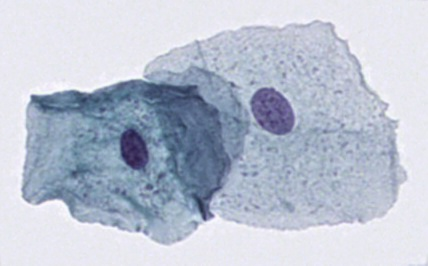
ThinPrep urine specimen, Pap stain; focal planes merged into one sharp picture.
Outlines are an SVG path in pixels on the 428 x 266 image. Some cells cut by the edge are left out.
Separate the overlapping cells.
2 superficial squamous cells.
Superficial squamous cell at d="M332 24L327 21H310L282 27L252 25L235 31H224L204 41H194L152 59L145 67L144 82L158 117L162 139L172 159L174 173L180 187L197 206L203 219L208 220L218 215L222 219L252 227L299 231L317 225L366 223L381 217L396 203L398 189L406 179L396 147V121L386 113L385 103L367 85L358 59L347 42L337 35Z"
Superficial squamous cell at d="M31 98L26 109V161L22 181V197L31 204L38 205L44 201L61 199L76 221L100 223L124 231H137L162 245L180 242L213 217L212 200L228 178L234 158L232 142L239 137L242 124L238 123L231 131L215 107L197 88L131 79L88 93L58 91Z"